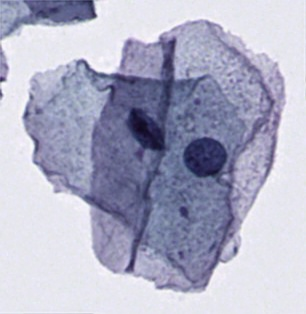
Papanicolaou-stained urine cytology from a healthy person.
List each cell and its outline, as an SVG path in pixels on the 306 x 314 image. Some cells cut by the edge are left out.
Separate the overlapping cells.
Cells identified: 2 superficial squamous cells.
1. Superficial squamous cell: d="M35 73L29 81V101L23 114V126L35 143L33 163L41 169L55 191L74 193L99 211L115 217L137 241L149 217L151 185L169 165L180 159L189 136V128L179 115V98L174 89L163 81L140 79L121 73L110 75L97 72L83 59L69 61L50 71Z"
2. Superficial squamous cell: d="M203 19L189 21L165 31L153 43H141L137 39L126 41L121 54L119 73L111 80L109 104L93 135V183L89 203L93 207L95 254L116 272L143 277L158 289L182 293L203 291L216 266L239 253V231L243 220L275 163L281 113L285 107V81L275 61L265 54L247 50L240 38Z"